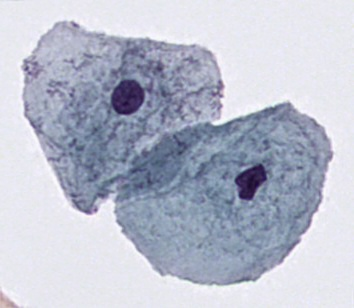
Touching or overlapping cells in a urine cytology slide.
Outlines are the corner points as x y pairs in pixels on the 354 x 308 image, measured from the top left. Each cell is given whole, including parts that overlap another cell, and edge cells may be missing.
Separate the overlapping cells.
Cells identified: 2 superficial squamous cells.
Superficial squamous epithelial cell at [56 24 23 62 23 110 71 206 83 214 95 214 105 198 144 196 168 186 200 140 203 130 219 121 223 115 221 101 225 87 214 55 207 48 193 44 171 44 148 38 121 38 103 32 87 32 73 22]
Superficial squamous epithelial cell at [320 125 293 105 281 102 265 110 229 120 221 126 200 124 174 132 161 139 123 176 113 206 115 220 134 247 163 276 175 276 204 286 232 286 253 282 285 260 310 227 321 204 325 172 333 150 328 136]